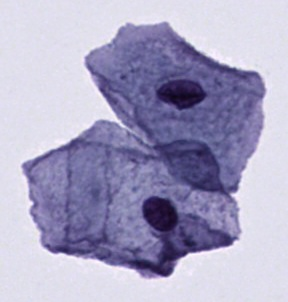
Touching or overlapping cells in a urine cytology slide.
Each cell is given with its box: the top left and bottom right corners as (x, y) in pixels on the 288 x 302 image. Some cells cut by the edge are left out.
- (84, 21), (266, 195): superficial squamous epithelial cell
- (22, 121), (242, 279): superficial squamous epithelial cell
In this view: 2 superficial squamous cells.